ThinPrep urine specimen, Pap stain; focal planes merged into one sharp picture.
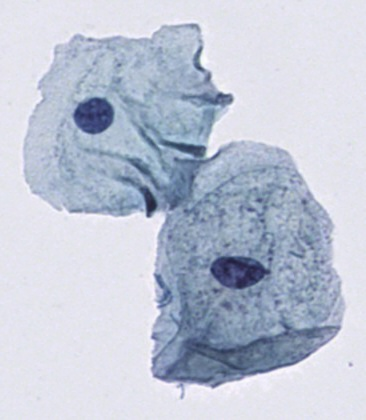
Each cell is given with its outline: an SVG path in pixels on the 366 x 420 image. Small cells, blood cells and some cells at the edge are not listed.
1. Superficial squamous epithelial cell: d="M197 24L163 26L149 38L75 36L56 47L53 63L39 83L41 100L29 118L23 146L25 180L35 194L59 210L75 214L129 216L139 212L154 216L159 212L171 211L191 198L198 168L209 152L211 128L233 102L230 94L220 92L214 87L208 70L201 62L203 33Z"
2. Superficial squamous epithelial cell: d="M278 146L235 141L223 143L214 158H177L175 171L167 187L168 216L156 244L155 292L162 312L153 332L155 349L152 364L154 374L159 380L215 388L232 385L242 379L271 373L312 357L343 325L346 303L342 282L333 270V226L324 208L312 197L303 175L288 154Z"
2 superficial squamous cells.